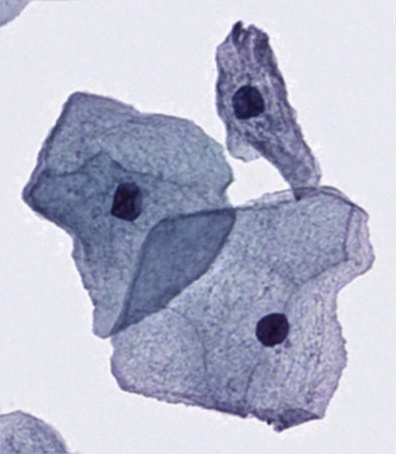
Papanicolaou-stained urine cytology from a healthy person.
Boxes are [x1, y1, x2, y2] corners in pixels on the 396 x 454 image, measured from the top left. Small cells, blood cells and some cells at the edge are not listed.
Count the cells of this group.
Cells identified: 3 superficial squamous cells.
Superficial squamous cells: [215, 20, 323, 202]; [22, 91, 234, 337]; [110, 185, 376, 431]